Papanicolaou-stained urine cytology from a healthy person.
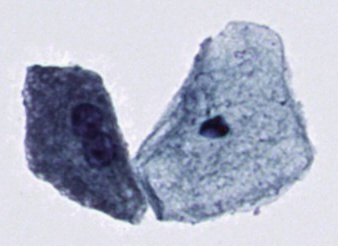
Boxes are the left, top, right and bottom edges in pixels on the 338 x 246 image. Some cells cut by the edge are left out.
1. Superficial squamous cell: left=133, top=21, right=315, bottom=223
2. Superficial squamous cell: left=23, top=65, right=147, bottom=225
2 superficial squamous cells.